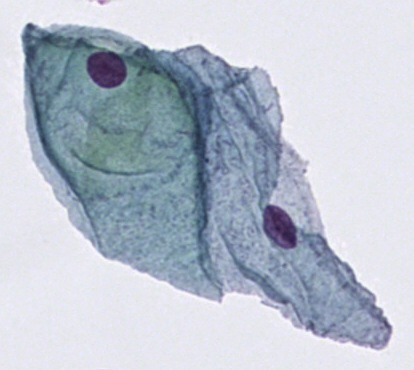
Touching or overlapping cells in a urine cytology slide.
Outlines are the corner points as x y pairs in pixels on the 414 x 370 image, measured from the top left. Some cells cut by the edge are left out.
1. Superficial squamous epithelial cell: [27 23 22 35 23 57 27 69 23 108 26 140 45 185 87 245 111 263 130 268 177 291 216 303 224 302 227 257 226 191 222 159 216 133 180 51 154 46 103 27]
2. Superficial squamous epithelial cell: [134 49 137 58 161 74 182 99 192 151 190 226 192 257 197 271 222 292 225 289 242 298 272 306 286 304 289 295 285 284 279 227 273 212 284 146 283 105 275 80 265 71 221 61 191 50 157 47]
3. Superficial squamous epithelial cell: [227 119 212 135 207 151 222 237 243 274 280 314 312 335 326 341 371 351 388 347 394 334 392 321 386 309 367 291 333 243 327 227 323 194 312 167 290 128 284 121 265 115 242 114]
Cells identified: 3 superficial squamous cells.